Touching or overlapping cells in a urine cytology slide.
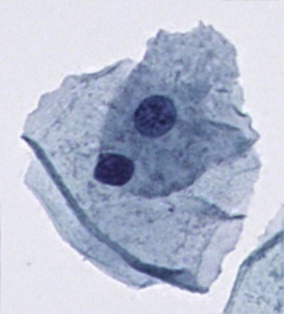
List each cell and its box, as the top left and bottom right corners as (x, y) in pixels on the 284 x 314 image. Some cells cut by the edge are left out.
Superficial squamous cells: (96, 25), (258, 199); (22, 59), (260, 295)
In this view: 2 superficial squamous cells.